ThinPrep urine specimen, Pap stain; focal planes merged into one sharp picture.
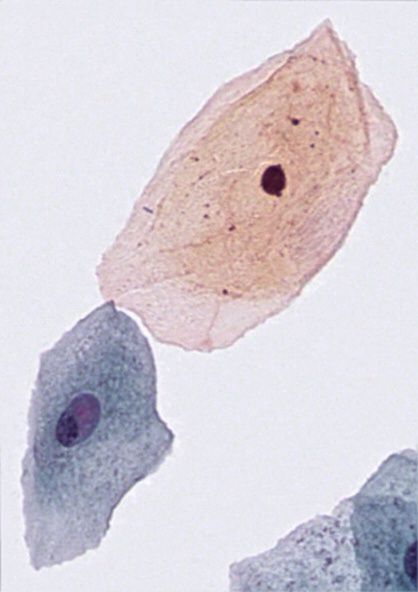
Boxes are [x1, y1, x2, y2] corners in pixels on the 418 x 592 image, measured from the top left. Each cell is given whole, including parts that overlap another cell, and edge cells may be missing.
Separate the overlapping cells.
Cells identified: 2 superficial squamous cells.
Superficial squamous cells: [97, 20, 397, 352]; [21, 302, 173, 570]